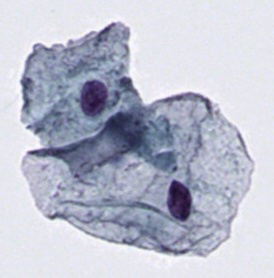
Papanicolaou-stained urine cytology from a healthy person.
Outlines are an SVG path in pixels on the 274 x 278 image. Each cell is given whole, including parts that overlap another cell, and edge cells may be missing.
- d="M123 23H112L104 29L89 32L79 39L59 45L37 43L24 67L21 78L23 105L19 121L33 131L45 149L67 158L80 169L113 163L139 153L145 145V108L129 79L131 34L129 27Z": superficial squamous epithelial cell
- d="M255 168L239 129L225 119L212 100L193 91L159 100L138 111L118 113L97 135L71 145H61L53 149H34L26 154L21 162V171L29 182L37 208L47 219L67 221L83 233L109 243L148 249L164 255L207 257L229 239L239 203L251 185V175Z": superficial squamous epithelial cell
Cells identified: 2 superficial squamous cells.